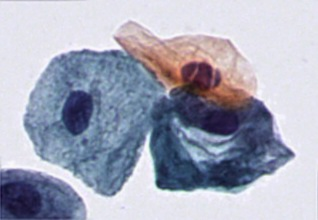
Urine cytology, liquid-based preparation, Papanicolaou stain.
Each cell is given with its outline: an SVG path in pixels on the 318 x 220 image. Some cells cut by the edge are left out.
1. Superficial squamous epithelial cell: d="M115 30L118 45L167 92H183L219 106L239 108L253 97L257 90L253 68L225 38L179 36L160 40L136 22H127Z"
2. Superficial squamous epithelial cell: d="M65 52L50 61L29 96L23 126L41 159L65 169L101 195L115 196L129 180L135 164L143 154L147 132L155 120V110L163 99L164 88L152 71L126 51Z"
3. Superficial squamous epithelial cell: d="M150 110L152 136L149 148L153 157L156 186L165 192L192 194L221 190L240 193L255 181L277 174L295 157L284 146L282 133L275 119L253 97L244 100L223 98L202 84L182 85L173 88L169 98L156 99Z"
4. Superficial squamous epithelial cell: d="M1 174L3 220H81L87 215V208L76 191L58 179L44 173L9 168Z"
Cells identified: 4 superficial squamous cells.